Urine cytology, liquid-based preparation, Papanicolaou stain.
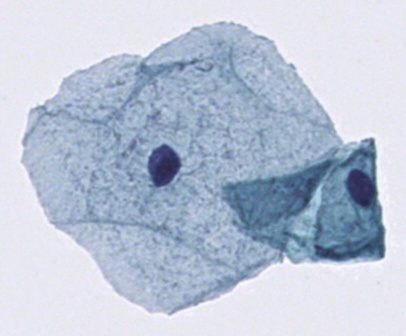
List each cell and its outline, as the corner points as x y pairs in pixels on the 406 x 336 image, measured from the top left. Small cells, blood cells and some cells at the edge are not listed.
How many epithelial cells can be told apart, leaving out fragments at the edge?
In this view: 2 superficial squamous cells.
1. Superficial squamous epithelial cell: [234 22 207 24 189 30 156 49 147 58 140 58 135 54 111 56 87 70 80 70 68 76 56 97 33 108 29 113 21 161 29 172 29 178 49 221 75 238 97 260 109 284 122 297 157 314 175 314 184 308 218 298 234 289 241 280 259 275 265 268 283 260 287 251 289 226 310 209 343 146 330 117 304 84 297 70 283 60 269 39 257 36]
2. Superficial squamous epithelial cell: [374 140 366 138 341 144 317 164 307 166 299 172 275 178 233 182 224 189 223 198 245 234 275 246 295 264 379 261 385 255 385 228 377 192 377 146]